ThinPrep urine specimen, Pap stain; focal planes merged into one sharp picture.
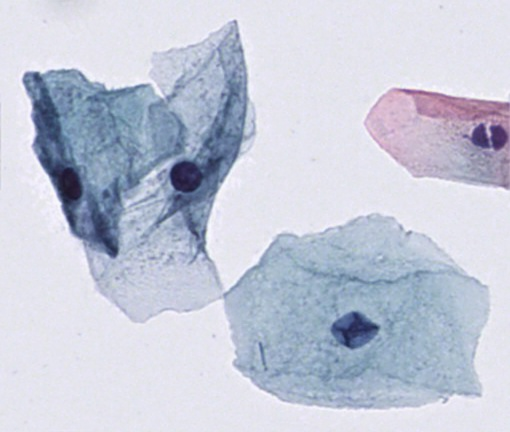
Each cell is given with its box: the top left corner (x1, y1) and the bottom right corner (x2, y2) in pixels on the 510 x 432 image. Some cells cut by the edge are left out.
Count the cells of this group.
3 superficial squamous cells.
- x1=20, y1=67, x2=183, y2=264: superficial squamous epithelial cell
- x1=76, y1=21, x2=255, y2=322: superficial squamous epithelial cell
- x1=223, y1=214, x2=491, y2=410: superficial squamous epithelial cell